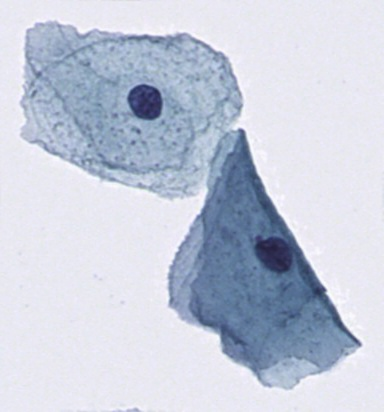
ThinPrep urine specimen, Pap stain; focal planes merged into one sharp picture.
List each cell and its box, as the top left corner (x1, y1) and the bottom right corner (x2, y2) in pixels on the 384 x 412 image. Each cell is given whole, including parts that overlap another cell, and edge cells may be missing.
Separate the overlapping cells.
In this view: 2 superficial squamous cells.
Superficial squamous epithelial cell at x1=22, y1=22, x2=242, y2=200
Superficial squamous epithelial cell at x1=168, y1=128, x2=362, y2=390